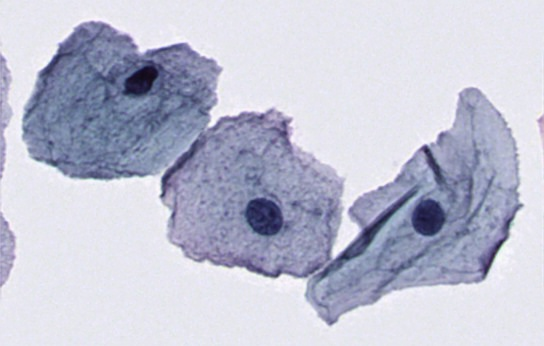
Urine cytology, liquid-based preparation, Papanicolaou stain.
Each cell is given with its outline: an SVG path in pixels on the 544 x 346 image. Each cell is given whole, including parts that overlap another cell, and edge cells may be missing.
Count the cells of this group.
Cells identified: 3 superficial squamous cells.
- d="M82 22L64 40L50 63L36 77L34 92L26 103L22 119V138L29 154L36 161L52 165L76 179L147 177L168 171L194 147L210 123V112L216 104V83L220 78V66L216 61L196 53L184 43L142 53L130 37L108 23Z": superficial squamous epithelial cell
- d="M223 117L206 129L161 177L160 198L172 212L166 226L169 242L179 247L192 261H203L220 267H242L273 279L280 275L308 279L322 272L330 265L332 246L342 223L343 181L333 168L320 163L309 152L295 146L290 138L292 119L280 110L271 109L262 113L247 111Z": superficial squamous epithelial cell
- d="M478 89L459 91L456 95L452 124L439 133L436 142L424 145L413 153L394 180L383 188L362 196L350 206V218L360 230L357 237L331 266L314 277L306 293L318 318L329 327H336L343 317L361 311L365 306L384 299L402 287L426 289L450 284L475 286L490 273L498 254L508 242L513 223L523 211L518 193L520 157L515 138L508 131L503 116L492 101Z": superficial squamous epithelial cell